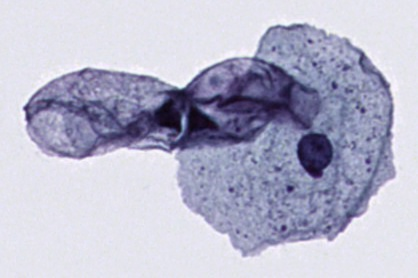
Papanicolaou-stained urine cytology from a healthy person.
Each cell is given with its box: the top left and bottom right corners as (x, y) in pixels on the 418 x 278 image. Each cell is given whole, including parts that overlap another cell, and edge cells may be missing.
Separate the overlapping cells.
In this view: 3 superficial squamous cells.
Superficial squamous cell at (181, 57), (321, 147)
Superficial squamous cell at (25, 67), (193, 159)
Superficial squamous cell at (177, 23), (395, 257)